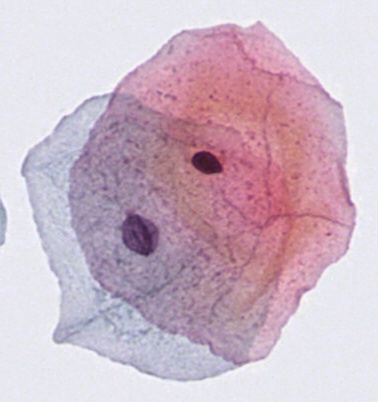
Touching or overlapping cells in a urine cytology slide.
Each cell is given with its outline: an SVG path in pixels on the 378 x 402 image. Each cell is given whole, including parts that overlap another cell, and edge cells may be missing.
1. Superficial squamous epithelial cell: d="M259 21L248 27L221 23L203 29H188L173 35L151 59L122 78L94 119L79 153L67 169L63 191L69 236L77 247L87 277L112 305L171 336L207 347L223 357L232 367L259 361L271 353L286 322L298 309L302 296L317 285L321 273L331 263L346 253L357 219V209L352 201L345 169L347 133L343 107L266 25Z"
2. Superficial squamous epithelial cell: d="M93 97L75 113L67 115L48 138L34 146L24 159L21 169L27 183L39 237L61 284L59 319L53 331L54 341L91 349L117 363H127L141 372L173 381H202L219 376L233 367L248 364L253 359L255 313L241 280L239 255L229 240V232L235 222L234 177L225 152L232 144L233 136L227 130L218 127H200L171 120L116 93Z"
In this view: 2 superficial squamous cells.